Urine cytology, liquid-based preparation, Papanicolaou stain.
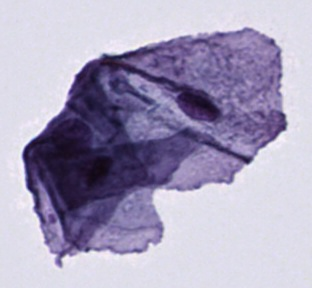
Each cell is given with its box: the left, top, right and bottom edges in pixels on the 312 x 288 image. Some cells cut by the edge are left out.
Superficial squamous cells: left=66, top=28, right=288, bottom=190; left=22, top=104, right=195, bottom=256
2 superficial squamous cells.